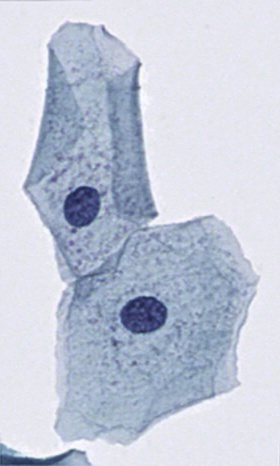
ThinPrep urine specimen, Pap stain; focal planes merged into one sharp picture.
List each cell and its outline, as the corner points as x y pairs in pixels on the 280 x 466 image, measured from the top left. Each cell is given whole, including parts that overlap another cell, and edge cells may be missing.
- [88 23 63 24 48 43 48 84 40 135 24 183 26 196 51 231 58 271 69 285 90 283 109 274 117 265 120 253 130 237 153 222 158 213 152 200 142 142 142 115 138 100 140 61 108 29]: superficial squamous epithelial cell
- [219 218 203 215 182 223 140 227 124 241 122 249 110 261 67 285 56 311 58 409 54 425 61 438 66 441 100 439 115 445 130 445 168 416 238 387 236 347 242 325 248 317 250 303 256 295 258 275 244 256 235 235]: superficial squamous epithelial cell
2 superficial squamous cells.